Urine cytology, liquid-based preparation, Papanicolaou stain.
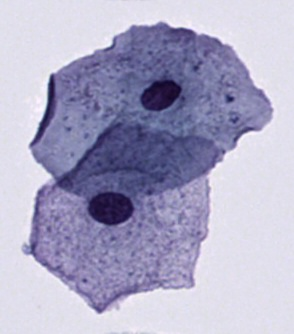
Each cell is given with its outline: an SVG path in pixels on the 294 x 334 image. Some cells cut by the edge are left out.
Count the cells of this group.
2 superficial squamous cells.
1. Superficial squamous cell: d="M269 99L253 85L250 74L234 50L219 39L197 35L185 28L175 29L166 23L134 25L120 34L109 49L81 57L52 75L47 87L45 117L29 145V151L58 184L83 197H91L109 187H117L129 193H156L205 177L215 167V163L235 147L240 136L248 131L263 129L273 116Z"
2. Superficial squamous cell: d="M208 140L199 137H177L170 133L153 131L134 121L116 122L103 131L87 155L75 167L45 183L38 191L26 251L82 297L93 311L107 313L117 308L132 293L153 289L193 288L195 264L199 259L203 240L209 235L211 201L207 174L221 159L218 148Z"